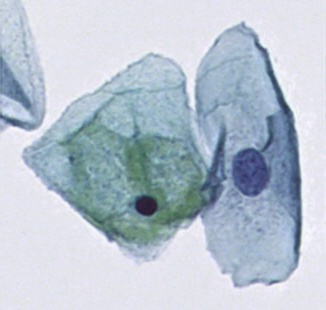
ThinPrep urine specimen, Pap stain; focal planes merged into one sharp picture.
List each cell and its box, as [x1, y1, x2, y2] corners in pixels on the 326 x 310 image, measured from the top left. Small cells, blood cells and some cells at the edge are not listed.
Superficial squamous cells: [195, 23, 303, 287]; [21, 53, 217, 263]
In this view: 2 superficial squamous cells.